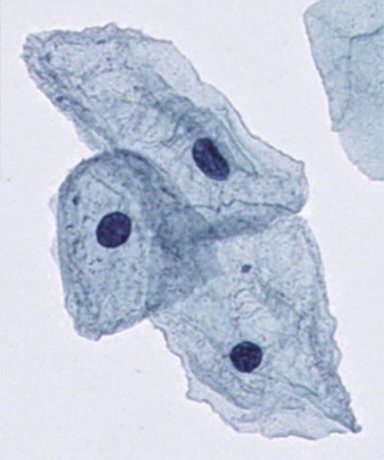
ThinPrep urine specimen, Pap stain; focal planes merged into one sharp picture.
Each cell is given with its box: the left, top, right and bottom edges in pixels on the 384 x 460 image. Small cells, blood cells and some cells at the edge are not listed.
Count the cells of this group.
Cells identified: 3 superficial squamous cells.
Superficial squamous cells: left=22, top=24, right=308, bottom=242; left=52, top=146, right=220, bottom=340; left=145, top=200, right=357, bottom=440